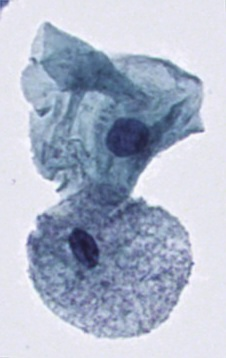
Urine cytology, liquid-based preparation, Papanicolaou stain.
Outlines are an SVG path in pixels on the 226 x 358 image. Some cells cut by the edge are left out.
1. Superficial squamous epithelial cell: d="M44 23L38 29L31 45V61L23 71L21 79L23 94L31 104L29 133L33 161L37 171L58 186L59 193L66 201H71L81 211L91 215H105L126 200L145 165L157 153L203 129V122L199 117L203 102V85L198 77L165 59L144 55L109 57L52 24Z"
2. Superficial squamous epithelial cell: d="M93 181L38 217L35 229L27 239L29 279L49 309L79 330L95 337H138L151 332L164 322L185 289L193 269L189 235L180 221L165 208L149 205L144 199L132 197L112 183Z"
2 superficial squamous cells.